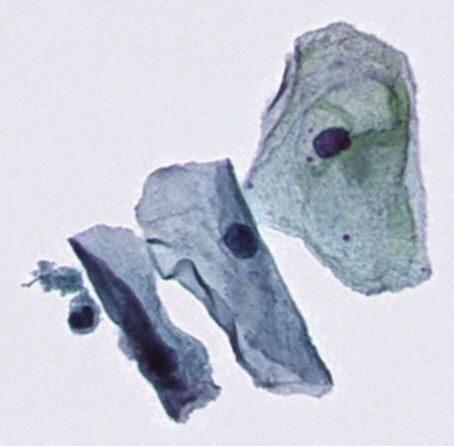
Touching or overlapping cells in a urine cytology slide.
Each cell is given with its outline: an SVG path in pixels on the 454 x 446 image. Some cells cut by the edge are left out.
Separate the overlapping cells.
Cells identified: 3 superficial squamous cells.
- d="M337 21L321 29L307 31L296 39L295 49L285 63L281 89L262 113L261 138L257 151L239 188L245 206L254 220L265 227L303 239L313 255L347 286L364 295L393 293L420 285L431 277V261L425 247L427 193L421 176L419 121L415 106L417 83L408 58L399 50L375 36L360 32L343 21Z": superficial squamous epithelial cell
- d="M155 169L145 179L141 198L135 207V220L143 235L142 242L147 260L158 278L177 281L202 301L214 322L228 335L236 361L249 373L255 387L277 395H327L333 387L331 373L317 353L301 313L261 237L256 216L243 195L231 161L218 159L205 163H180Z": superficial squamous epithelial cell
- d="M70 239L69 244L84 265L107 314L121 327L118 347L136 361L143 377L154 387L169 417L178 423H185L193 411L215 401L221 391L213 377L206 346L197 337L175 327L157 291V270L149 243L125 227L95 225Z": superficial squamous epithelial cell